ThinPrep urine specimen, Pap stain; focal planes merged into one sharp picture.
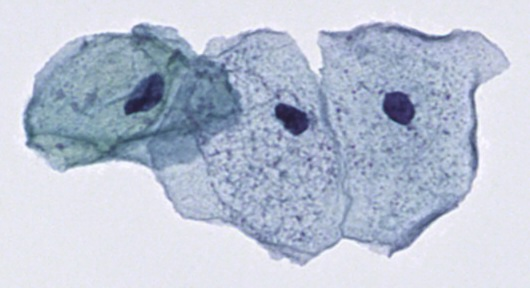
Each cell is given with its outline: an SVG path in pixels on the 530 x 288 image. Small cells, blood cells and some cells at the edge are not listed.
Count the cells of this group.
3 superficial squamous cells.
1. Superficial squamous epithelial cell: d="M243 96L222 63L209 56H197L175 28L138 24L128 34L100 32L76 38L62 47L36 76L33 96L23 114L27 147L37 152L51 168L61 172L85 164L111 160L141 162L158 170L196 160L204 145L233 130L243 116Z"
2. Superficial squamous epithelial cell: d="M481 33L455 30L444 36H432L400 24L375 22L343 32L323 30L317 34V43L323 54V116L337 146L339 183L343 195L341 234L349 240L359 242L376 254L391 256L413 243L433 221L460 205L470 192L479 168V121L475 92L483 82L499 75L509 66L506 55Z"
3. Superficial squamous epithelial cell: d="M209 40L204 54L196 58L179 85L170 110L149 138L147 164L181 217L235 226L248 237L257 240L271 257L285 258L302 266L342 239L343 221L349 208V199L345 192V158L341 142L327 116V96L323 84L297 43L286 32L259 28L228 38Z"